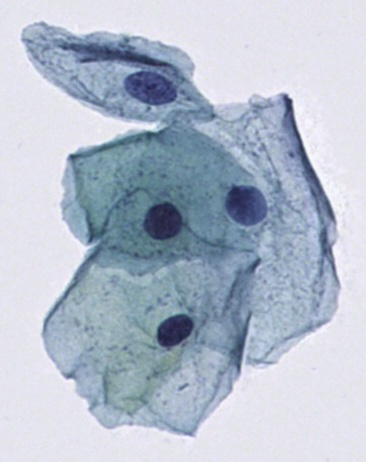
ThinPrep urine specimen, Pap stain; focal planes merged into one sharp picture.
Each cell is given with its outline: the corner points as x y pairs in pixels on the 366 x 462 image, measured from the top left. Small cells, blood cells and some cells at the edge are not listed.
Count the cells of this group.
4 superficial squamous cells.
1. Superficial squamous cell: [23 30 21 41 36 70 69 96 107 117 130 123 155 125 163 131 186 131 211 117 213 107 193 83 193 61 177 47 155 43 143 37 116 35 106 31 75 35 45 23 33 23]
2. Superficial squamous cell: [259 192 222 144 193 125 179 121 159 131 132 129 109 143 83 147 71 154 63 171 61 215 75 237 85 245 91 245 92 255 101 265 123 269 135 275 149 275 183 259 203 259 213 263 254 260 263 212]
3. Superficial squamous cell: [73 153 67 160 63 176 63 214 69 227 80 240 91 245 86 260 137 277 171 269 173 271 173 284 183 297 190 301 207 301 209 303 203 319 202 333 210 345 239 359 248 367 262 369 278 362 301 339 323 326 334 315 339 303 339 279 333 258 333 246 337 241 337 220 333 205 305 153 295 123 293 103 287 94 279 93 266 99 253 95 243 103 196 108 175 117 157 131 135 129 109 143]
4. Superficial squamous cell: [133 195 116 209 101 239 92 246 70 284 45 317 44 346 59 371 74 381 79 395 87 401 91 413 101 424 109 428 123 425 157 427 178 435 195 435 204 420 228 396 241 371 243 350 253 313 257 255 251 249 228 247 203 239 194 232 186 213 173 199]